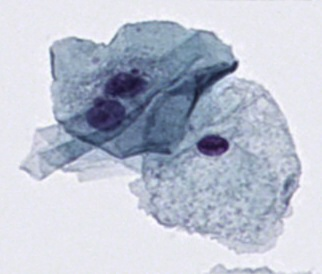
Urine cytology, liquid-based preparation, Papanicolaou stain.
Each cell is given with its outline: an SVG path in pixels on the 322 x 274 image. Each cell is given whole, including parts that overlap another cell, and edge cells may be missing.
Superficial squamous cell at d="M233 51L216 34L209 31H191L173 21L128 23L116 32L107 45L75 37L59 39L51 45L53 115L67 137L80 147L101 149L119 159H132L145 153L170 155L185 141L191 111L198 99L215 81L236 71L237 61Z"
Superficial squamous cell at d="M232 51L217 36L195 28L177 47L118 63L110 70L96 95L80 113L60 125L36 128L28 151L19 164L20 169L34 181L56 176L62 171H69L80 178L95 177L108 180L150 166L176 136L188 106L206 95L237 66Z"
Superficial squamous cell at d="M200 70L158 94L132 125L129 136L140 146L143 157L141 175L132 182L131 190L139 207L163 227L183 229L187 233L210 237L237 253H265L276 243L285 227L286 219L293 211L291 197L301 179V161L284 115L263 85L235 77L230 72L215 67Z"
3 superficial squamous cells.